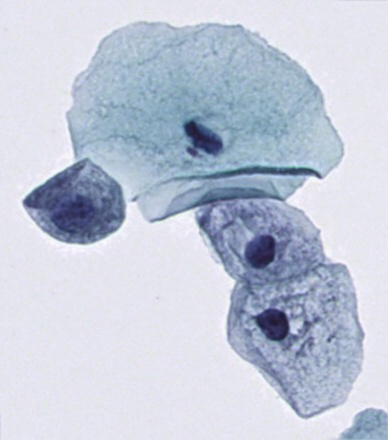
Touching or overlapping cells in a urine cytology slide.
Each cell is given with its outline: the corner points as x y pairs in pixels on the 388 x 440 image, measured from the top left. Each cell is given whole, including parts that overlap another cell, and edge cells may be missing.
Superficial squamous cell at [72 85 74 104 66 117 75 156 93 161 112 176 126 198 150 222 158 222 208 202 234 198 287 200 309 179 323 178 332 172 344 156 344 144 328 119 322 93 303 67 259 35 238 24 170 26 164 22 134 22 117 29 101 41 92 62]
Superficial squamous cell at [78 160 32 190 22 205 36 226 56 240 89 246 120 228 126 218 126 198 117 182 89 160]
Superficial squamous cell at [194 212 198 230 212 256 229 275 246 286 258 290 287 288 314 272 325 260 322 238 306 214 282 198 256 188 229 188 215 192 197 206]
Superficial squamous cell at [326 260 299 270 244 277 237 282 232 291 226 325 229 344 239 355 254 364 274 390 304 418 312 418 324 410 343 405 364 364 364 332 358 320 356 290 350 272 345 265]
4 superficial squamous cells.